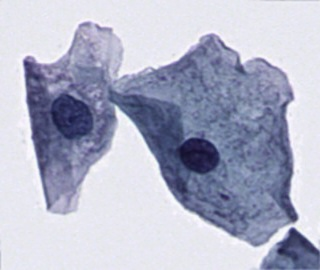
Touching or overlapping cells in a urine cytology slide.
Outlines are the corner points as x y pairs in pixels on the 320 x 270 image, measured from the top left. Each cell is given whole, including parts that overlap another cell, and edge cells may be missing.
- [89 21 79 24 70 50 55 63 44 65 30 57 24 61 26 101 44 199 49 212 59 215 78 209 82 181 94 163 111 149 118 123 110 87 122 63 122 45 111 29]: superficial squamous cell
- [112 80 108 86 112 103 134 121 160 165 162 179 172 195 185 208 214 227 255 247 262 247 282 227 298 222 298 211 290 201 294 158 286 122 286 109 292 103 294 93 284 72 264 59 242 61 235 50 225 45 218 35 209 33 172 65 148 67 140 73]: superficial squamous cell
Cells identified: 2 superficial squamous cells.